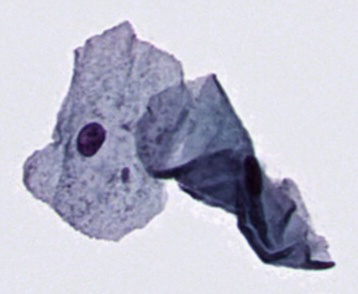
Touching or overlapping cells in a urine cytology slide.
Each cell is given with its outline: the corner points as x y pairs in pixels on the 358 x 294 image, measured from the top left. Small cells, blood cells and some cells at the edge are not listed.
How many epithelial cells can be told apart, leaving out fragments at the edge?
2 superficial squamous cells.
Superficial squamous cell at [127 21 99 35 93 35 75 51 73 79 55 121 53 141 41 150 31 153 23 164 23 186 29 193 49 205 66 224 81 234 107 241 123 239 129 231 146 226 162 212 167 204 165 184 175 175 177 151 189 129 191 98 178 59 159 47 137 39 135 30]
Superficial squamous cell at [152 98 133 136 135 153 146 175 161 182 174 182 198 203 231 210 237 217 239 230 259 259 270 267 280 270 322 270 336 267 328 242 307 207 300 184 293 178 279 180 267 171 257 155 242 115 214 71 207 71 175 84]